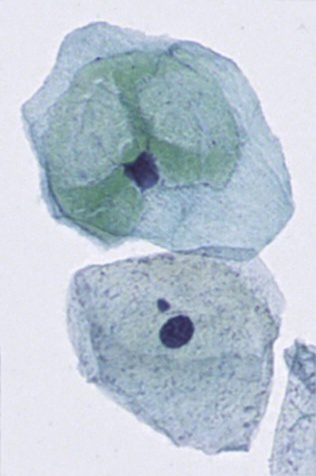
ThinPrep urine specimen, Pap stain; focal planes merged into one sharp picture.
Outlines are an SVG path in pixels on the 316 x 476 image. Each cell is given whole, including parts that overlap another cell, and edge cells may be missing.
Superficial squamous cell at d="M70 32L60 47L51 75L22 109L25 134L38 158L42 174V197L52 217L104 248H112L130 238L148 240L173 252H202L236 264L253 259L289 222L294 214V197L281 144L264 119L260 102L239 68L230 58L196 42L172 40L166 36H145L138 31L118 28L105 22H94Z"
Superficial squamous cell at d="M80 268L73 276L66 293V329L82 378L182 448H194L206 454L250 450L268 408L274 376L272 350L280 334V318L286 306L283 294L264 262L253 252L242 248L204 246L194 250H167Z"
Cells identified: 2 superficial squamous cells.